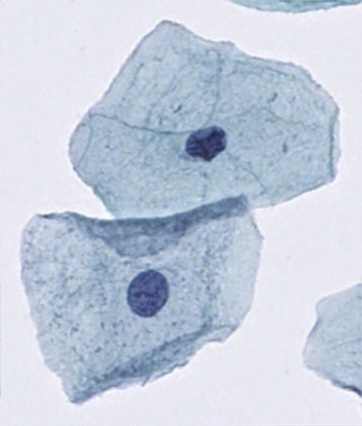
Touching or overlapping cells in a urine cytology slide.
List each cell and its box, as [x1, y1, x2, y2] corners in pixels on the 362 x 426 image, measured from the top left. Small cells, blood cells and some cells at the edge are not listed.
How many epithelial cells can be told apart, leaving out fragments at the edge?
In this view: 2 superficial squamous cells.
Superficial squamous cells: [69, 21, 341, 241]; [21, 197, 263, 405]